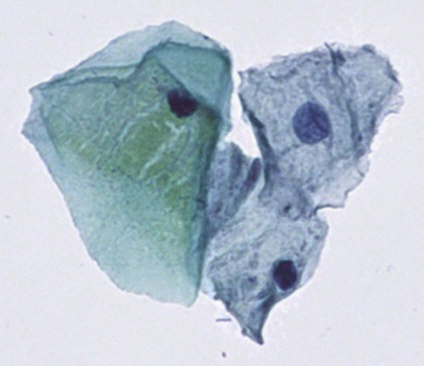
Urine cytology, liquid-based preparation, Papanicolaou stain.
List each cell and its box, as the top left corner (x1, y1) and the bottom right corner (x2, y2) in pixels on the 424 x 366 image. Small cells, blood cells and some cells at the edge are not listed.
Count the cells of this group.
Cells identified: 3 superficial squamous cells.
1. Superficial squamous cell: x1=238, y1=45, x2=404, y2=217
2. Superficial squamous cell: x1=22, y1=21, x2=241, y2=305
3. Superficial squamous cell: x1=194, y1=167, x2=328, y2=343